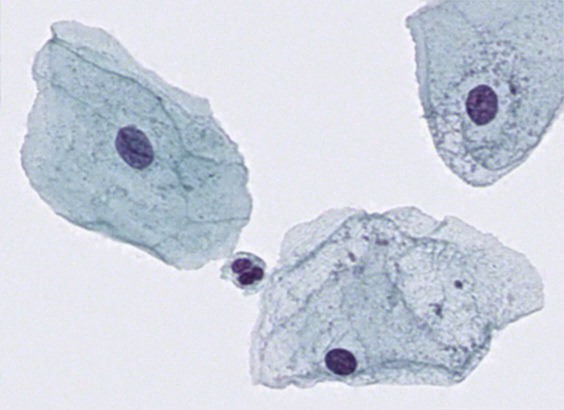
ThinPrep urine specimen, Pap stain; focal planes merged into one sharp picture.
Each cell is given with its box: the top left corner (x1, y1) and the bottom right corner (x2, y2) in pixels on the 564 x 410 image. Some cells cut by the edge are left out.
Superficial squamous epithelial cell at x1=406, y1=1, x2=564, y2=187
Superficial squamous epithelial cell at x1=20, y1=21, x2=252, y2=271
Superficial squamous epithelial cell at x1=248, y1=207, x2=546, y2=389
Cells identified: 3 superficial squamous cells.